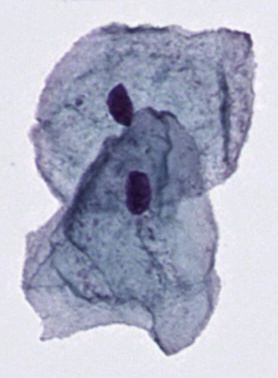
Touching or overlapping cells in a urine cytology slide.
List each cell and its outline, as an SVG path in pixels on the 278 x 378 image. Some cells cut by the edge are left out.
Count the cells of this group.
In this view: 2 superficial squamous cells.
- d="M247 32L223 27L193 33L177 25L127 27L123 23H111L93 29L81 37L46 79L35 111L37 120L29 131V138L35 149L37 170L55 197L75 211H123L131 217L145 219L151 215H161L185 199L203 195L233 175L239 152L247 141L255 103L253 83L257 63L253 53V41Z": superficial squamous epithelial cell
- d="M173 115L155 109H143L132 116L104 146L78 185L74 198L45 225L27 233L21 288L25 299L42 319L43 341L62 339L77 331L102 325L126 323L147 330L160 350L167 355H175L193 344L207 327L217 307L221 291V279L215 271L219 225L215 220L213 205L207 197L209 183L203 175L195 142Z": superficial squamous epithelial cell